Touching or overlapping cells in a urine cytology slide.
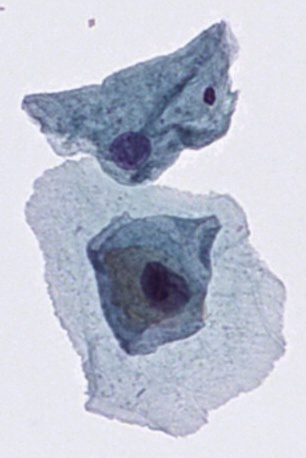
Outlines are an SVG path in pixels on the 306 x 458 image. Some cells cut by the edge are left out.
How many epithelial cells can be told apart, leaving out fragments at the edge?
Cells identified: 3 superficial squamous cells.
1. Superficial squamous cell: d="M239 46L228 24L217 23L183 49L115 71L102 85H83L70 91L31 93L22 100L21 106L43 131L51 149L59 156L91 155L103 173L118 184L147 185L172 166L183 150L203 149L229 131L231 117L237 105V93L231 85L229 67L239 52Z"
2. Superficial squamous cell: d="M219 216L193 217L172 213L131 216L122 212L88 246L97 297L108 324L126 356H149L168 344H173L185 334L204 329L202 310L212 286L213 258L222 229Z"
3. Superficial squamous cell: d="M45 171L35 182L33 194L25 205V217L41 245L45 259L43 274L53 303L54 315L61 327L69 333V339L83 363L87 383L85 409L122 423L143 425L176 437H184L200 430L210 412L237 394L259 387L273 371L277 359L285 353L283 313L287 289L251 245L246 217L234 198L223 193L193 195L165 185L125 187L109 179L90 159L65 161Z"